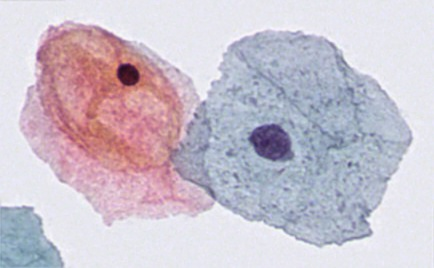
Touching or overlapping cells in a urine cytology slide.
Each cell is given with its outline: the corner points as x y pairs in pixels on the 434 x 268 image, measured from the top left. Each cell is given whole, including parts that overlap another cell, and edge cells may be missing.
1. Superficial squamous epithelial cell: [44 31 35 55 35 80 27 90 19 117 19 129 37 156 53 168 63 184 75 188 108 224 115 224 132 216 159 220 169 216 197 216 207 212 215 202 207 164 207 148 213 129 207 106 203 104 193 80 147 46 121 39 101 26 69 21 55 24]
2. Superficial squamous epithelial cell: [233 43 224 53 221 73 212 84 206 101 173 154 175 169 227 210 251 222 262 222 283 230 301 242 314 246 330 246 369 237 371 227 367 216 376 209 385 195 388 180 413 138 392 99 374 79 352 69 335 44 319 36 263 30]
In this view: 2 superficial squamous cells.